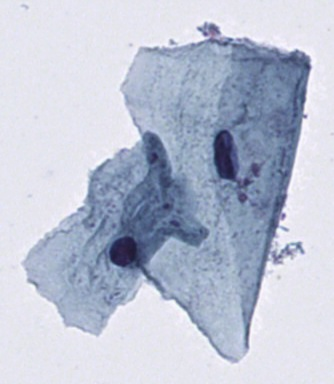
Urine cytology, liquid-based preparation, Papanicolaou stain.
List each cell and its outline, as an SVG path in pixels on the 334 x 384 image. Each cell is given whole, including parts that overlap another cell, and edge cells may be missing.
Superficial squamous cell at d="M141 48L121 86L125 104L141 133L139 148L145 160L143 177L125 195L121 211L125 253L163 297L178 304L189 314L221 358L227 362H239L249 348L251 318L258 302L271 242L283 217L305 112L311 60L305 52L281 50L268 44H257L249 38H218L199 44Z"
Superficial squamous cell at d="M155 134H143L139 144L117 151L107 162L93 170L89 179L87 199L81 208L42 237L23 260V270L28 280L41 296L57 306L61 318L69 327L99 336L116 309L133 300L143 284L149 260L163 244L171 239L197 244L203 236L199 203L193 187L172 170L166 149Z"
In this view: 2 superficial squamous cells.